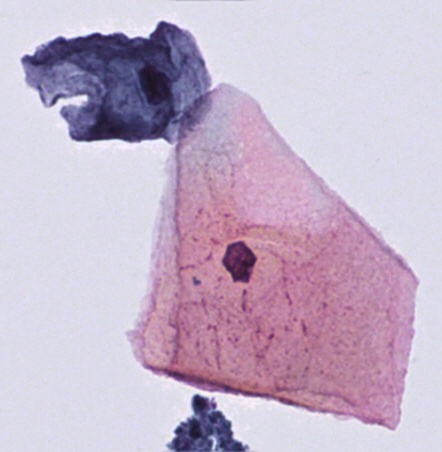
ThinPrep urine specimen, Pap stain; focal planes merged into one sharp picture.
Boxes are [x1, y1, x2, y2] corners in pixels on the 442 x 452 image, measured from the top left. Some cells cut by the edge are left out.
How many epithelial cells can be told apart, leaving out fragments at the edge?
Cells identified: 2 superficial squamous cells.
Superficial squamous epithelial cell at [21, 22, 213, 144]
Superficial squamous epithelial cell at [127, 84, 419, 430]